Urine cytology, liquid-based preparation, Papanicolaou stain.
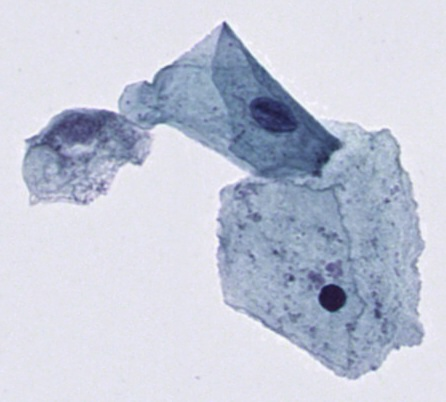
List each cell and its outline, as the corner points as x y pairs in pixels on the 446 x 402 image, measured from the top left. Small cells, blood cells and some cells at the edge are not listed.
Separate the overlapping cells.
3 superficial squamous cells.
- [119 97 121 115 138 127 149 129 161 123 170 125 187 137 221 153 241 170 262 179 317 176 339 147 338 138 291 99 287 91 258 64 227 23 221 23 207 39 162 68 151 83 130 84]: superficial squamous epithelial cell
- [151 135 112 111 67 109 47 123 41 133 30 138 25 146 22 171 32 203 87 205 108 194 115 176 123 165 140 165 146 161 153 147]: superficial squamous epithelial cell
- [331 121 326 125 313 124 295 137 280 160 271 168 251 174 219 191 221 205 217 215 217 267 221 293 226 304 305 349 337 375 345 379 357 379 380 368 393 349 417 346 425 337 417 311 421 296 421 277 417 270 417 261 425 249 425 243 419 227 419 214 413 197 411 178 401 165 399 144 390 130 366 131 355 123]: superficial squamous epithelial cell